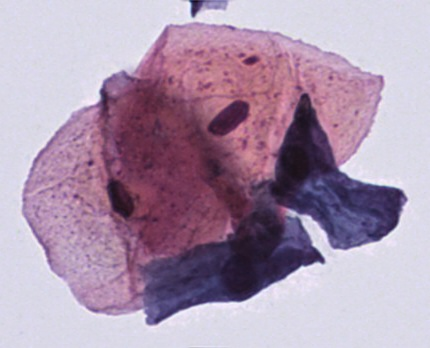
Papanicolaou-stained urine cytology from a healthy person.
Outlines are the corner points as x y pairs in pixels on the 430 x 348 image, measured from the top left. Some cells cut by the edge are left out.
Superficial squamous epithelial cell at [169 24 146 52 134 75 105 96 101 104 101 127 107 144 110 170 152 208 168 211 184 205 193 193 195 184 203 180 222 201 233 224 241 228 255 218 265 218 278 212 279 197 282 192 300 188 318 173 335 169 347 162 372 128 385 86 382 76 363 72 334 52 323 52 311 44 275 32 203 22]
Superficial squamous epithelial cell at [302 101 279 154 273 183 273 198 276 204 313 218 322 227 330 244 340 250 377 241 392 231 399 222 407 201 404 192 385 186 361 184 339 172 325 132 319 126 308 102]
Superficial squamous epithelial cell at [126 72 119 72 108 78 101 87 100 102 95 106 83 107 72 113 71 118 41 148 31 164 21 204 23 218 45 250 50 269 65 280 82 306 105 316 123 316 144 308 153 286 160 284 177 268 197 261 209 246 229 237 237 224 248 219 251 214 239 185 233 160 210 137 188 102 158 80 139 78]
Superficial squamous epithelial cell at [323 255 313 246 303 224 296 218 285 218 283 215 276 218 259 218 227 240 200 244 178 256 159 259 147 265 143 271 145 321 149 326 156 326 183 308 207 302 243 302 267 286 283 280 294 270 323 261]
4 superficial squamous cells.